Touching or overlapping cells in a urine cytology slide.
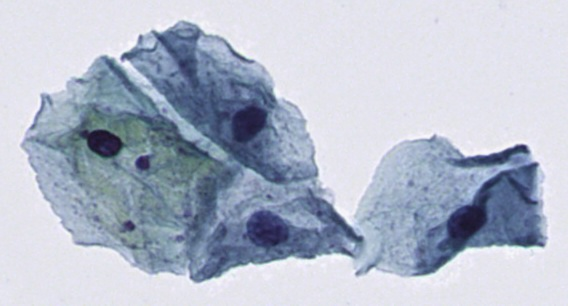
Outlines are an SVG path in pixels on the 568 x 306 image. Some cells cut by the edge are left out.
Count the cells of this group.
In this view: 4 superficial squamous cells.
- d="M125 55L124 59L157 88L166 103L186 123L215 142L236 164L276 183H299L317 179L314 145L308 137L300 109L293 103L280 100L274 91V81L269 72L250 58L236 53L226 39L204 33L194 24L182 21L168 31H150L140 35L137 45Z": superficial squamous epithelial cell
- d="M102 55L85 74L72 79L64 91L43 95L37 117L22 139L23 150L40 190L75 244L112 247L127 262L148 273H186L195 257L206 247L216 223L218 199L240 177V162L213 138L176 117L153 96L144 82L121 68L119 62L108 55Z": superficial squamous epithelial cell
- d="M541 167L532 161L529 149L523 145L498 153L465 157L440 135L398 143L382 157L373 181L354 215V227L360 239L356 272L360 274L379 269L405 277L429 275L468 247H544L548 241V221L544 215V173Z": superficial squamous epithelial cell
- d="M200 179L196 211L186 229L192 280L201 283L246 263L260 265L286 257L310 259L328 253L348 255L354 260L356 271H360V264L366 255V244L357 230L339 215L329 191L317 184L316 179L278 177L248 167L243 169L236 163L216 169Z": superficial squamous epithelial cell